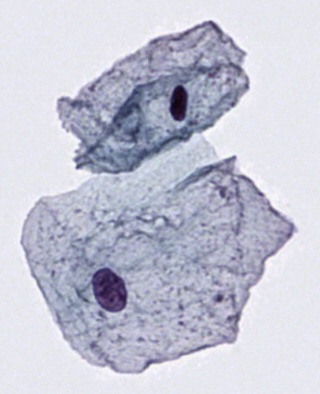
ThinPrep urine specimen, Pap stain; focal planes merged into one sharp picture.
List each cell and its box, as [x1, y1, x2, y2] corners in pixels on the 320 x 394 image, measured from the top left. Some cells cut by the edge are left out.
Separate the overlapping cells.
In this view: 2 superficial squamous cells.
- [58, 21, 250, 175]: superficial squamous epithelial cell
- [20, 135, 296, 375]: superficial squamous epithelial cell